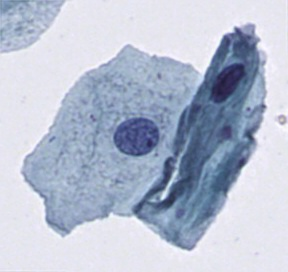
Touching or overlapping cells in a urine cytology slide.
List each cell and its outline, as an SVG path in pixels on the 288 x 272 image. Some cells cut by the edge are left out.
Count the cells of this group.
Cells identified: 2 superficial squamous cells.
1. Superficial squamous epithelial cell: d="M253 22L234 26L222 38L208 72L177 123L174 147L165 163L162 179L133 209V213L153 233L189 254L228 204L236 180L256 150L255 136L267 112L268 86L264 69L268 60L258 47L261 39L256 34V24Z"
2. Superficial squamous epithelial cell: d="M193 64L171 57L146 55L135 47L126 45L119 54L85 73L70 87L51 128L27 152L23 168L28 183L42 194L45 200L46 221L57 238L63 240L75 227L111 215L128 219L157 213L171 207L180 196L194 191L210 155L233 137V123L217 87Z"